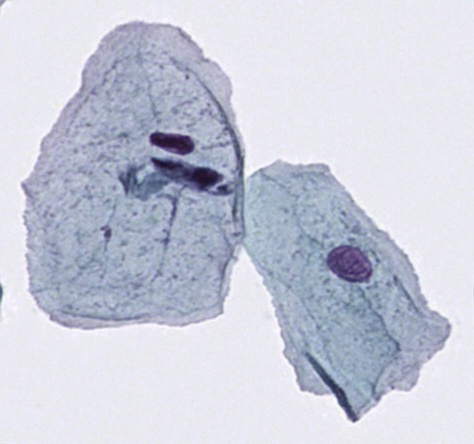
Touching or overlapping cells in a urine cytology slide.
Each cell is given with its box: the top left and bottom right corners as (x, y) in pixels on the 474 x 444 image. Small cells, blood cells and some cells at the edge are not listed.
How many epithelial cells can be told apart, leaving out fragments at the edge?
Cells identified: 2 superficial squamous cells.
Superficial squamous cells: (21, 22), (247, 330); (227, 160), (451, 422)